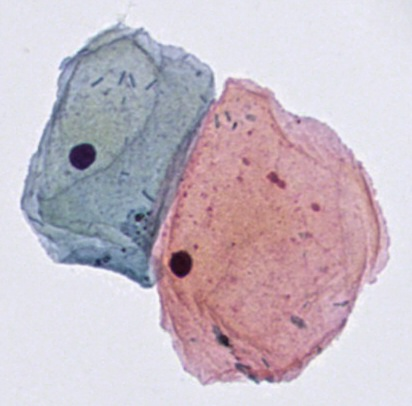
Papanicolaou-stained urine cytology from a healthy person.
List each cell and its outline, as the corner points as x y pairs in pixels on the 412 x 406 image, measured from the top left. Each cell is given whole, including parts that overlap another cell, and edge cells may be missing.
1. Superficial squamous cell: [116 25 90 39 74 57 68 57 62 62 56 103 38 150 29 163 20 208 28 225 53 261 62 265 88 265 116 271 130 277 138 285 152 287 158 273 152 259 152 247 190 167 196 141 216 102 216 87 212 71 184 49 162 45 144 29]
2. Superficial squamous cell: [233 77 223 84 217 100 207 108 195 128 176 145 168 157 162 173 152 186 148 209 139 221 136 232 148 249 148 260 160 297 160 324 170 333 182 367 200 383 208 385 236 381 287 383 294 381 310 361 344 331 364 285 377 280 386 267 390 253 390 235 369 173 335 131 315 118 297 117 289 113 269 89 253 80]
Cells identified: 2 superficial squamous cells.